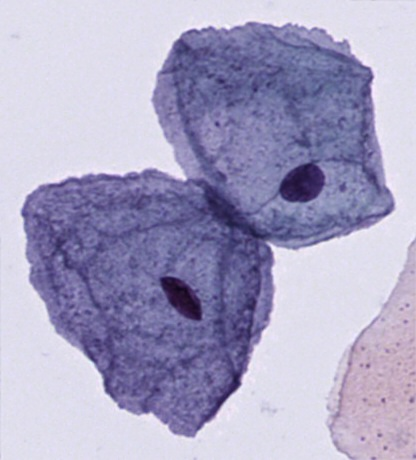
Touching or overlapping cells in a urine cytology slide.
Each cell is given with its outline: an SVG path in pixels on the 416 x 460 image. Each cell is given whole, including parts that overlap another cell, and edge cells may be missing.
- d="M177 39L156 76L152 104L163 134L174 150L177 166L191 181L203 188L208 196L210 210L216 218L238 232L265 240L274 246L305 248L356 230L370 228L390 214L396 203L386 186L382 152L376 136L374 105L370 95L373 72L352 56L347 45L332 41L322 28H303L294 24L270 26L264 22H248L228 30L217 26L189 30Z": superficial squamous epithelial cell
- d="M42 184L26 199L22 207V218L26 231V256L31 263L30 282L46 305L52 326L60 336L93 361L104 378L106 393L120 408L133 414H154L176 435L198 434L205 423L215 416L224 400L239 388L252 352L272 318L274 252L257 233L245 213L240 212L222 190L202 180H180L162 171L145 170L125 176L88 174L78 178H66L54 184Z": superficial squamous epithelial cell
Cells identified: 2 superficial squamous cells.